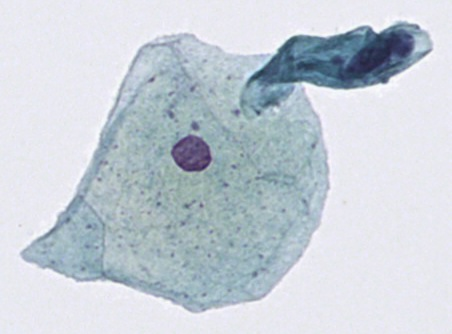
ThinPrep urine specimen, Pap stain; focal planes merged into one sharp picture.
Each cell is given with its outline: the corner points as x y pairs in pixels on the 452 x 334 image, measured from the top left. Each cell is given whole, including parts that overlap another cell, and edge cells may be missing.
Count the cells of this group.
2 superficial squamous cells.
1. Superficial squamous epithelial cell: [432 39 421 27 407 21 400 21 378 33 370 25 360 25 352 31 332 37 298 35 288 39 278 49 266 67 256 73 256 79 262 87 268 89 288 83 307 83 328 89 361 89 382 85 428 55 432 50]
2. Superficial squamous epithelial cell: [176 33 152 39 136 53 75 196 58 215 54 227 30 243 22 257 28 263 46 267 76 281 104 279 121 283 148 295 172 301 191 313 203 313 208 309 262 298 302 257 322 218 330 186 328 155 320 119 310 105 303 87 285 76 274 60 264 55 225 53 214 45 202 42 192 33]